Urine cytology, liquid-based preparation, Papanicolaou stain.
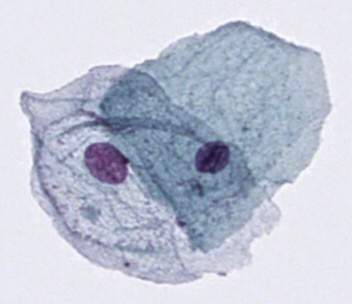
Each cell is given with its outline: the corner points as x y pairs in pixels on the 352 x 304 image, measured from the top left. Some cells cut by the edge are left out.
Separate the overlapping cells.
In this view: 2 superficial squamous cells.
1. Superficial squamous epithelial cell: [241 20 226 23 206 34 186 36 169 45 156 60 142 62 131 70 122 70 107 87 98 105 103 130 129 165 138 185 151 201 170 214 178 228 191 241 202 248 214 248 235 235 276 190 296 178 309 165 317 152 322 124 332 106 322 58 316 50 292 44]
2. Superficial squamous epithelial cell: [21 95 20 108 27 116 32 130 32 194 52 218 60 236 98 266 162 284 184 284 201 278 204 274 225 276 250 264 253 242 272 230 282 216 280 208 270 200 272 187 261 181 238 146 210 123 175 105 148 70 127 70 122 66 105 64 92 68 88 74 63 88 44 94 24 92]